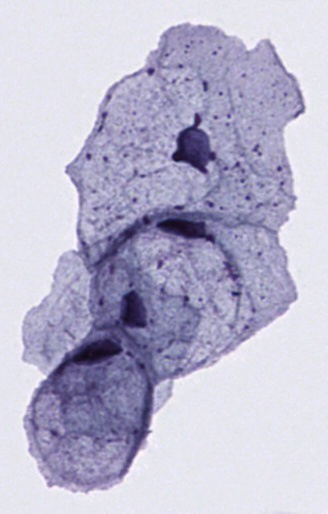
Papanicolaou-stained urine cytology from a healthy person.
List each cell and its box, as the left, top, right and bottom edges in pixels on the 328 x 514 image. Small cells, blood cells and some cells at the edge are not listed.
1. Superficial squamous cell: left=66, top=23, right=306, bottom=273
2. Superficial squamous cell: left=69, top=211, right=298, bottom=381
3. Superficial squamous cell: left=22, top=225, right=200, bottom=383
Cells identified: 3 superficial squamous cells.